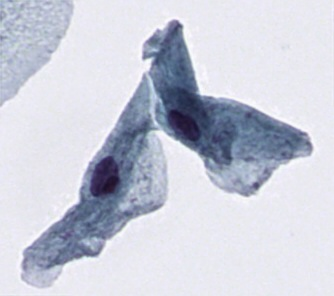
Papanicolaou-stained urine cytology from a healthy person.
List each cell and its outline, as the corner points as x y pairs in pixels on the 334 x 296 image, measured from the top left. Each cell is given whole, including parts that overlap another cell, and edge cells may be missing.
Superficial squamous epithelial cell at [169 22 156 56 149 66 149 78 157 94 155 118 165 133 201 156 207 176 214 185 241 196 253 196 279 166 295 159 307 158 312 154 313 144 310 138 293 126 283 124 241 102 199 95 185 48 183 29 177 20]
Superficial squamous epithelial cell at [149 77 140 82 116 126 90 162 81 182 79 202 67 210 59 222 42 233 23 255 21 276 26 283 37 288 53 286 65 264 99 256 107 240 124 225 139 216 157 211 167 200 169 175 163 141 155 126 155 95]
2 superficial squamous cells.